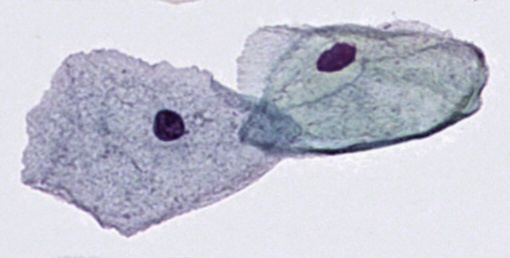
ThinPrep urine specimen, Pap stain; focal planes merged into one sharp picture.
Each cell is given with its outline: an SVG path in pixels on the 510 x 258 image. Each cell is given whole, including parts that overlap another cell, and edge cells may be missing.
Superficial squamous cell at d="M487 57L472 43L455 39L449 32L437 31L423 21H392L381 27L348 24L266 25L248 37L235 64L237 87L253 101L243 127V138L275 159H305L359 153L421 139L481 109V92L489 81Z"
Superficial squamous cell at d="M20 180L23 185L91 213L101 227L115 229L126 237H133L177 215L216 203L255 183L276 162L292 153L299 142V126L285 111L275 105L237 93L215 79L209 71L199 67H174L165 61L145 63L115 49H93L69 55L55 72L43 99L28 112L25 121L29 142L23 151Z"
2 superficial squamous cells.